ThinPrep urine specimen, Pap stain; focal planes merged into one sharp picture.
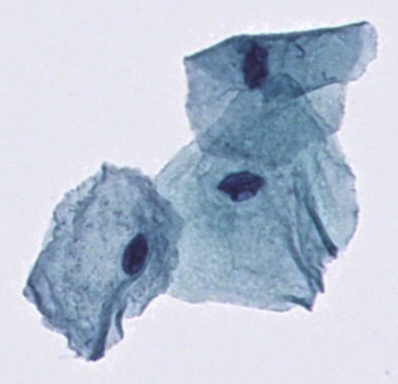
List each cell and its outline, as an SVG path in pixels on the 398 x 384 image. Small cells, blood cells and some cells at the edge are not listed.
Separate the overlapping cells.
3 superficial squamous cells.
Superficial squamous epithelial cell at d="M373 24L355 22L321 30L283 34H241L186 57L183 60L187 76L185 110L196 132L199 146L213 156L277 166L287 163L307 146L335 134L343 122L345 84L363 75L377 52V34Z"
Superficial squamous epithelial cell at d="M252 92L241 96L215 124L185 146L156 178L155 196L147 223L153 258L169 275V294L185 302H227L272 312H287L296 306L310 308L315 304V298L323 288V270L355 234L359 217V206L355 197V176L346 163L333 132L324 125L305 96L289 92Z"
Superficial squamous epithelial cell at d="M109 163L99 174L87 178L64 196L53 213L41 253L23 288L25 298L39 308L43 316V325L55 332H61L76 355L90 362L101 360L109 348L120 343L125 319L143 313L153 298L169 288L172 274L179 264L177 244L183 228V220L175 208L160 197L150 177L136 168Z"